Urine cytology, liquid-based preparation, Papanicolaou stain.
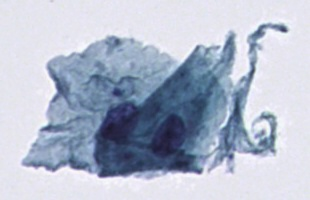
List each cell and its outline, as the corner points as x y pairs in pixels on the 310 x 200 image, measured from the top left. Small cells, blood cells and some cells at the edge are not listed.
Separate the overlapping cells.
In this view: 2 superficial squamous cells.
Superficial squamous cell at [205 96 183 63 173 60 169 53 157 52 148 48 144 42 130 37 111 35 100 43 92 44 83 52 74 51 68 56 56 55 46 63 47 72 57 90 48 104 47 125 39 130 22 166 33 167 35 170 45 168 50 174 69 166 90 174 123 174 140 178 161 176 181 163 193 146 207 136 209 129 203 122 206 111]
Superficial squamous cell at [233 32 228 33 222 48 198 45 175 75 140 107 126 116 114 118 102 125 96 140 96 160 100 179 135 177 148 181 169 174 204 174 208 153 218 140 229 113 234 86 231 73 238 49 238 41]